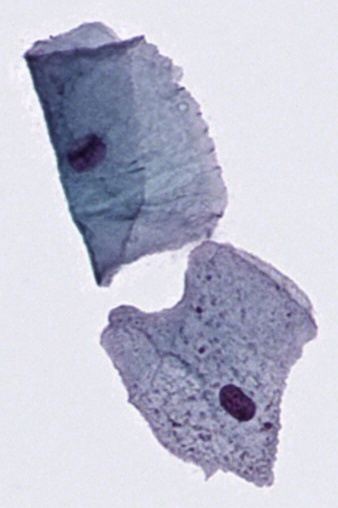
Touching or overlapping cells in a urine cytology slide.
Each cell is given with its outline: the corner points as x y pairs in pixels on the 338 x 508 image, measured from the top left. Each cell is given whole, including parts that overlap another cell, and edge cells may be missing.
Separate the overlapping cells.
2 superficial squamous cells.
- [91 22 60 36 38 41 28 50 25 63 33 78 49 138 57 155 59 177 67 196 71 218 87 246 96 281 101 286 109 286 123 264 155 252 179 250 211 237 227 208 228 196 215 155 214 142 199 104 181 85 182 71 143 37 135 36 120 42 109 28]: superficial squamous epithelial cell
- [211 240 192 250 185 272 183 296 176 305 152 314 132 306 116 306 109 314 109 322 101 332 99 342 117 368 129 402 139 410 160 444 171 454 199 466 206 476 231 472 256 486 271 488 275 482 273 468 277 458 281 403 287 376 303 354 305 344 316 337 318 328 311 301 293 280 255 255 235 248 232 244]: superficial squamous epithelial cell